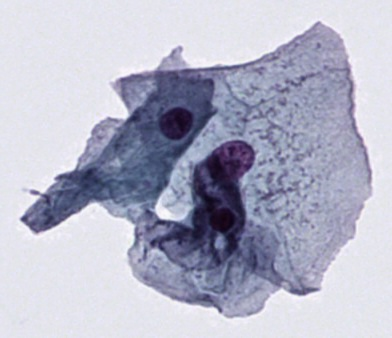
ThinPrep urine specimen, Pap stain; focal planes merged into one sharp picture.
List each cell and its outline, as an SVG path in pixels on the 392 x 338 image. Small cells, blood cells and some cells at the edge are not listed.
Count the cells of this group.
In this view: 4 superficial squamous cells.
- d="M208 71H157L155 87L147 100L121 122L109 140L104 155L116 162V169L110 176L98 181L96 194L98 201L114 216L131 219L138 213L151 211L166 189L174 168L212 119L216 92Z": superficial squamous cell
- d="M324 23L311 26L304 34L250 63L234 67L161 71L156 91L149 102L130 116V120L148 132L154 156L168 177L173 174L172 181L162 190V205L170 215L184 210L183 227L188 240L195 245L219 247L224 255L242 261L274 286L282 287L293 295H311L321 289L325 271L339 250L353 237L363 205L372 193V170L368 153L354 120V79L348 54L339 35Z": superficial squamous cell
- d="M155 128L123 114L107 115L90 139L78 166L27 210L22 218L23 226L36 238H42L60 229L89 207L115 203L135 195L150 182L165 152Z": superficial squamous cell
- d="M136 219L134 238L127 250V262L131 273L137 281L165 298L189 306L212 305L228 317L248 320L256 317L266 302L276 297L285 287V276L277 263L281 246L280 233L222 195L210 194L192 209L179 215H163L151 211Z": superficial squamous cell